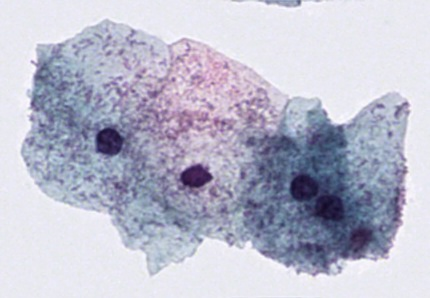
ThinPrep urine specimen, Pap stain; focal planes merged into one sharp picture.
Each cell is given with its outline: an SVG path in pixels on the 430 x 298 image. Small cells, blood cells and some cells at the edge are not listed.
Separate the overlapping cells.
Cells identified: 3 superficial squamous cells.
- d="M39 46V63L29 92L31 127L21 146V156L39 189L67 205L103 211L125 232L138 233L143 222L162 220L179 224L197 235L193 222L181 213L178 207L177 167L173 158V147L191 120L177 75L183 48L167 45L152 35L108 19L62 43H45Z": superficial squamous cell
- d="M193 39H181L167 47L165 67L161 72L139 70L134 73L125 86L121 105V125L129 142L127 173L111 207V218L125 246L129 249H140L146 253L150 273H157L170 264L187 258L206 237L221 239L234 247H243L273 223L276 206L293 193L307 147L303 136L294 133L290 128L293 115V100L283 95L251 67L227 58L205 43Z": superficial squamous cell
- d="M402 96L397 93L384 94L345 125L332 123L317 98L295 97L291 100L281 129L260 143L239 181L237 196L251 242L260 254L304 275H335L341 270V261L365 257L382 258L388 254L401 224L408 172L405 135L411 108Z": superficial squamous cell